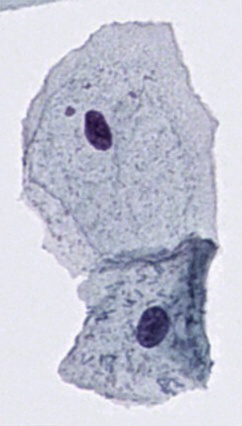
Papanicolaou-stained urine cytology from a healthy person.
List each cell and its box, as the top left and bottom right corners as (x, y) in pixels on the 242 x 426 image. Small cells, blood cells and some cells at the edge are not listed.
Superficial squamous cells: (21, 21), (219, 279); (59, 239), (219, 407)
2 superficial squamous cells.